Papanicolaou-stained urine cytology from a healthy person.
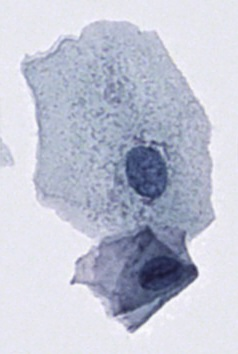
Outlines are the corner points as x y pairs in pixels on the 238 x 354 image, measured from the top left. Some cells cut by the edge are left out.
Superficial squamous epithelial cell at [24 58 21 70 33 95 37 120 37 165 33 174 33 185 39 203 51 207 74 228 96 241 121 247 154 243 168 249 180 249 190 238 213 223 213 163 209 155 211 125 205 111 189 89 184 75 171 61 156 32 141 31 127 21 99 21 84 28 77 37 61 37 47 53]
Superficial squamous epithelial cell at [175 235 159 235 151 229 139 229 135 233 107 237 76 262 73 283 89 287 103 303 107 315 117 319 128 332 135 333 165 303 187 289 199 276 199 270 187 253 184 241]
Cells identified: 2 superficial squamous cells.